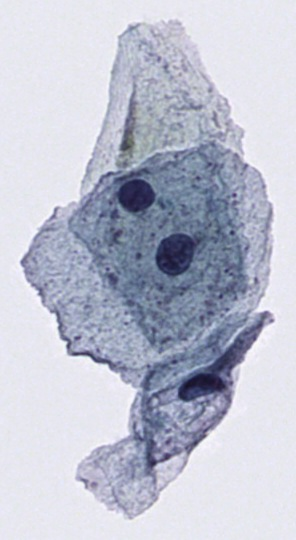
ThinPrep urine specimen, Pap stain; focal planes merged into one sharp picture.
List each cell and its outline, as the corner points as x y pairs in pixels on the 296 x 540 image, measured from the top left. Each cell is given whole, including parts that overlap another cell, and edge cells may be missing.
Superficial squamous cell at [178 20 157 24 137 22 123 31 119 37 118 53 110 78 107 114 92 158 86 166 82 198 72 207 70 220 75 237 89 253 107 288 120 301 132 307 140 315 145 327 152 332 184 332 180 317 188 312 208 310 215 318 231 314 237 310 238 301 223 300 222 287 240 270 246 285 251 283 243 266 244 240 236 206 236 192 249 167 240 152 244 132 233 123 228 100 214 87 194 42]
Superficial squamous cell at [221 147 201 146 179 154 163 154 150 159 135 170 107 176 78 204 55 209 39 230 22 258 22 269 26 280 36 288 42 304 58 321 58 333 68 346 68 353 73 356 90 356 99 363 106 364 126 384 142 391 161 392 172 388 190 371 208 367 225 358 232 349 234 340 255 321 258 314 254 312 260 299 256 272 268 267 272 249 274 212 266 196 261 173]
Superficial squamous cell at [264 314 252 317 228 350 206 366 184 370 179 364 170 361 152 366 130 408 129 435 115 444 100 446 84 458 76 470 76 478 81 485 106 507 120 512 124 518 136 518 146 512 156 502 161 491 184 470 196 446 231 410 238 373 246 352 252 348 262 329 271 322]
Cells identified: 3 superficial squamous cells.